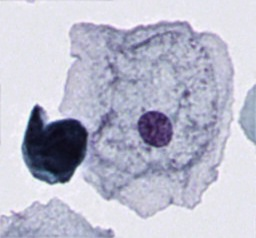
Papanicolaou-stained urine cytology from a healthy person.
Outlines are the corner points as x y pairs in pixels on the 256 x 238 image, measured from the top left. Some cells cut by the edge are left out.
1. Superficial squamous epithelial cell: [78 23 70 29 72 63 66 76 60 111 64 117 78 123 84 131 82 176 100 197 118 201 143 218 151 217 172 205 184 209 198 207 206 189 218 178 226 139 232 127 234 67 225 43 215 33 196 32 186 21 159 21 130 29 117 29 96 23]
2. Urothelial cell: [37 105 30 115 22 142 22 156 28 170 37 180 50 185 63 185 74 177 84 159 88 134 83 125 74 119 49 121 46 109]
1 superficial squamous cell and 1 urothelial cell.